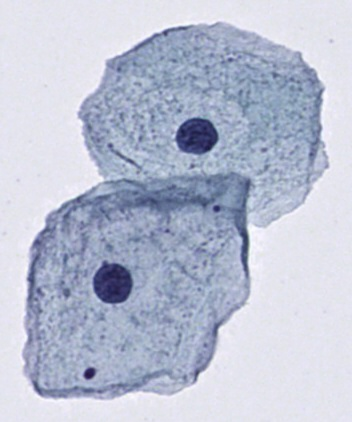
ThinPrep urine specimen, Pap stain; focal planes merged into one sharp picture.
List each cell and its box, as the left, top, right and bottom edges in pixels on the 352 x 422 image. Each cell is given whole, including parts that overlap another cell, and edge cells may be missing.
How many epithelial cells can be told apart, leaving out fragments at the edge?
In this view: 2 superficial squamous cells.
1. Superficial squamous cell: left=78, top=23, right=330, bottom=227
2. Superficial squamous cell: left=24, top=175, right=250, bottom=399